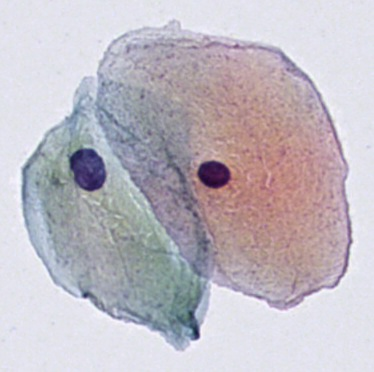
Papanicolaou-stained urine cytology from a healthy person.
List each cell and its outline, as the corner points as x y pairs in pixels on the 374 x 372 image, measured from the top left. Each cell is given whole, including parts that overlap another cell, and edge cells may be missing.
Superficial squamous epithelial cell at [113 40 97 73 95 116 117 160 138 185 156 217 177 244 181 256 201 276 224 288 260 298 277 310 290 310 305 296 338 285 347 272 349 248 353 238 345 194 345 180 349 168 335 124 311 78 284 53 270 44 183 30 177 22 170 22 159 28 133 30]
Superficial squamous epithelial cell at [91 76 78 86 73 112 44 135 23 167 21 206 29 238 45 262 50 276 63 290 87 299 110 317 147 326 168 339 176 349 185 350 199 338 209 308 209 282 215 270 214 247 201 213 197 191 189 175 193 160 191 118 174 97 135 80 105 82]
Cells identified: 2 superficial squamous cells.